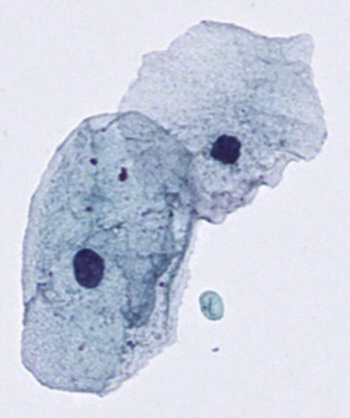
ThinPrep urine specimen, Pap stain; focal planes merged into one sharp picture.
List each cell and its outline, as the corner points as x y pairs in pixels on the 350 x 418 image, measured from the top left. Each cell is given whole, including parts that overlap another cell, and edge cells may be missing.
1. Superficial squamous cell: [307 33 294 37 265 37 230 23 205 21 191 27 166 50 147 53 141 61 138 77 128 89 121 109 115 116 119 133 135 151 132 169 136 176 197 218 213 225 221 225 233 211 252 202 259 187 277 186 287 164 314 158 327 139 327 129 311 71 313 37]
2. Superficial squamous cell: [137 111 102 113 81 121 51 158 32 195 23 240 21 269 25 302 21 360 31 375 45 388 93 393 106 397 142 370 176 339 177 313 189 281 187 256 195 240 196 223 204 216 205 197 187 148]
Cells identified: 2 superficial squamous cells.